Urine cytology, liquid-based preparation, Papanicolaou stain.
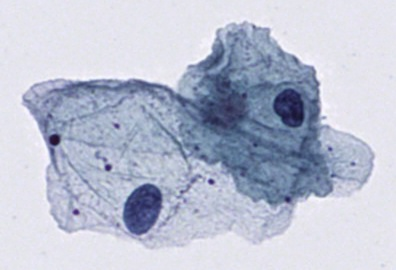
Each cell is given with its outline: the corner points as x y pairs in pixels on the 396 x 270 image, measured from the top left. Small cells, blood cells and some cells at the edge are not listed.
1. Superficial squamous epithelial cell: [218 29 211 54 204 61 186 69 176 87 176 99 182 117 180 136 184 144 196 156 223 166 246 195 275 203 300 203 302 199 312 195 334 195 333 174 320 145 324 126 320 88 315 70 282 50 270 31 262 25 239 21]
2. Superficial squamous epithelial cell: [184 71 179 82 177 117 180 139 189 157 200 164 218 167 240 196 254 206 284 210 309 200 342 200 366 186 376 157 372 147 358 137 329 125 307 100 276 86 218 66 192 63]
3. Superficial squamous epithelial cell: [22 95 22 101 40 126 50 151 50 163 46 171 46 194 54 221 66 233 89 229 134 239 148 249 184 247 195 239 215 237 228 231 236 232 251 243 262 243 287 230 294 216 294 205 314 195 324 181 324 169 315 149 306 155 290 155 248 131 219 125 202 106 182 98 164 85 140 79 51 79 32 85]
Cells identified: 3 superficial squamous cells.